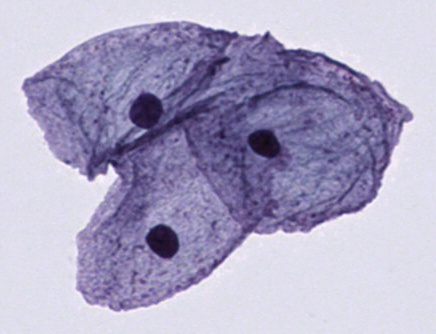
Touching or overlapping cells in a urine cytology slide.
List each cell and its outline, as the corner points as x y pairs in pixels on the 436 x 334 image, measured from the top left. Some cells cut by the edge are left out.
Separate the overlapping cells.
In this view: 3 superficial squamous cells.
Superficial squamous cell at [235 34 222 29 206 28 190 21 134 25 98 35 82 42 56 63 46 66 22 83 22 90 28 101 28 113 43 130 50 151 61 162 78 169 87 178 98 179 110 166 129 179 149 175 153 171 152 157 173 131 182 127 184 117 192 105 218 83 226 65 228 47]
Superficial squamous cell at [233 35 216 59 207 61 196 69 172 120 173 125 183 131 197 168 215 196 247 230 262 235 270 235 276 231 305 233 320 223 344 214 356 213 367 206 380 188 383 173 390 163 402 127 412 119 411 111 394 101 378 82 322 53 307 49 285 49 268 33 249 37]
Superficial squamous cell at [276 133 268 127 253 129 244 114 230 109 224 103 202 98 162 128 122 147 112 161 119 177 76 239 76 287 87 304 113 311 150 307 180 294 206 278 251 232 268 233 274 230 270 182 283 154 282 144]